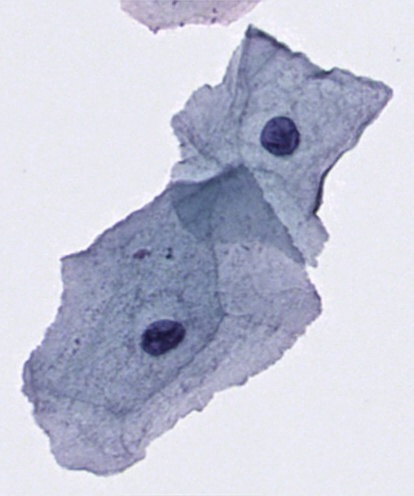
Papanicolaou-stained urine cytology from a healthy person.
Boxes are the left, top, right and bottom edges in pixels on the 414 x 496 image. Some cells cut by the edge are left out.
- left=165, top=26, right=393, bottom=266: superficial squamous cell
- left=23, top=166, right=321, bottom=476: superficial squamous cell
Cells identified: 2 superficial squamous cells.